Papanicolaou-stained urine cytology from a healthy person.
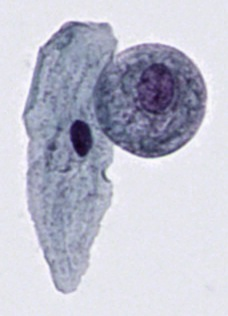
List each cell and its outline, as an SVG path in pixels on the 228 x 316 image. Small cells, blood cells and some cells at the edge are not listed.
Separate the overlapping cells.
In this view: 2 superficial squamous cells.
1. Superficial squamous cell: d="M138 44L115 54L100 72L94 86L92 104L97 122L118 148L143 158H161L174 153L192 140L206 114L208 89L201 72L184 53L164 44Z"
2. Superficial squamous cell: d="M104 22H66L38 52L22 115L28 132L26 202L52 281L57 289L65 294L74 292L79 286L80 278L89 264L90 248L98 236L100 222L112 201V184L108 172L114 148L119 142L130 110L126 68L120 60L118 42L112 27Z"